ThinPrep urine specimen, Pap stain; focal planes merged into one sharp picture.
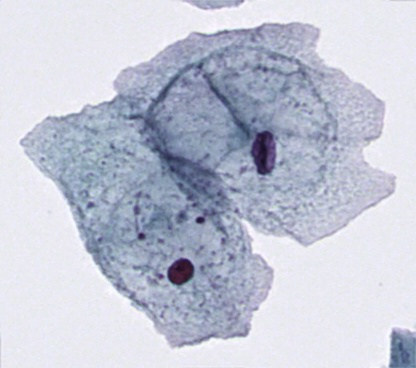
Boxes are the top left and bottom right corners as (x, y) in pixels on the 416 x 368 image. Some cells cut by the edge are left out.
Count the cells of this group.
In this view: 2 superficial squamous cells.
- (114, 22), (396, 244): superficial squamous cell
- (20, 96), (274, 348): superficial squamous cell